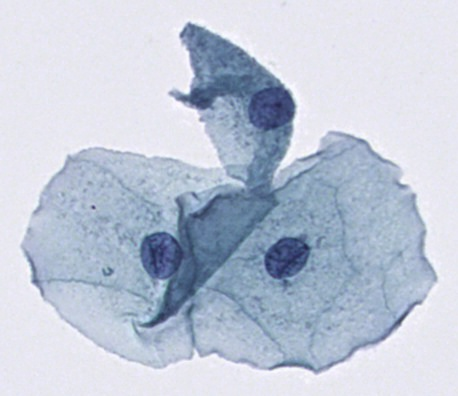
Papanicolaou-stained urine cytology from a healthy person.
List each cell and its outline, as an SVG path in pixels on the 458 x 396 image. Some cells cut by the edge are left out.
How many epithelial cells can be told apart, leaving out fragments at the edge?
Cells identified: 3 superficial squamous cells.
Superficial squamous epithelial cell at d="M183 26L180 39L189 52L193 84L187 92H175L174 98L198 112L207 136L233 180L243 182L249 190L269 192L272 177L291 144L295 117L294 99L275 76L235 45L196 24Z"
Superficial squamous epithelial cell at d="M71 154L41 193V199L31 214L29 227L21 244L23 253L31 264L32 282L42 297L65 320L111 353L153 368H165L174 362L190 359L197 354L191 304L209 278L269 212L273 203L271 187L266 183L243 186L232 182L218 168H201L162 156L147 157L137 152L89 148Z"
Superficial squamous epithelial cell at d="M400 167L380 157L361 138L343 132H329L324 136L318 151L291 162L271 179L249 182L245 186L225 184L199 203L186 205L179 226L185 254L177 274L169 283L165 304L170 310H183L187 313L196 353L199 356L219 354L227 360L261 370L298 366L312 372H324L339 362H345L357 350L375 346L393 334L405 316L426 298L437 280L436 272L425 256L427 231L419 216L415 193L402 183Z"